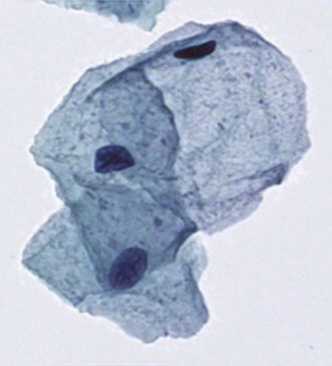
Urine cytology, liquid-based preparation, Papanicolaou stain.
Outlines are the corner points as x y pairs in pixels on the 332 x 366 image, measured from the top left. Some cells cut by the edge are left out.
Superficial squamous epithelial cell at [192 21 167 33 144 53 105 65 98 78 89 85 84 99 90 118 89 139 95 165 102 171 131 174 136 184 162 208 186 219 200 232 218 233 248 217 260 205 266 189 280 183 310 149 311 139 306 127 306 89 288 57 251 28 236 21 220 21 214 25]
Superficial squamous epithelial cell at [134 57 124 57 96 66 84 73 48 117 30 147 35 162 54 179 56 194 66 203 88 251 104 272 118 280 133 277 152 265 169 261 174 257 186 234 196 230 174 182 174 166 180 150 180 135 174 113 157 85 136 65]
Superficial squamous epithelial cell at [24 247 22 265 50 291 83 313 112 320 127 334 144 343 156 343 164 337 190 338 201 330 210 316 200 291 200 279 208 265 208 253 204 244 194 237 196 228 170 185 160 185 152 189 138 185 106 185 90 190 53 214]
In this view: 3 superficial squamous cells.